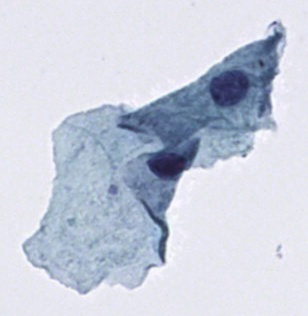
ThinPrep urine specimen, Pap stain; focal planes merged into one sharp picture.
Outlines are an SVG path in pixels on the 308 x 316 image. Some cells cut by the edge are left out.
- d="M283 26L278 22L274 23L266 37L232 53L190 86H184L136 112L123 113L122 125L126 130L154 138L170 150L178 151L189 166L210 168L222 160L246 155L252 150V135L260 130H276V120L272 114V83L277 76L286 44Z": superficial squamous epithelial cell
- d="M120 106H102L72 114L52 134V155L56 176L50 206L35 234L22 247L27 259L34 266L42 268L54 280L81 294H88L102 282L137 288L151 269L165 265L168 260L170 236L166 210L174 198L176 184L192 166L194 146L190 141L166 144L130 110Z": superficial squamous epithelial cell
In this view: 2 superficial squamous cells.